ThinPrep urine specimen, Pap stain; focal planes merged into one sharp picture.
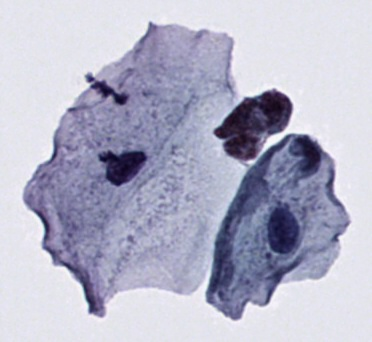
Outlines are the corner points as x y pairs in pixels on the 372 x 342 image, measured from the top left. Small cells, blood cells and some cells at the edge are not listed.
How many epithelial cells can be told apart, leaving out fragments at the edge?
Cells identified: 2 superficial squamous cells and 1 urothelial cell.
Urothelial cell at [294 106 282 92 266 89 254 97 242 100 218 127 218 137 226 141 243 133 268 135 286 129]
Superficial squamous epithelial cell at [224 33 208 29 193 31 181 25 150 25 141 40 127 54 101 68 89 88 61 117 54 134 54 151 51 158 39 166 24 189 24 203 46 225 42 248 48 251 56 264 75 276 84 289 91 313 97 317 105 316 106 303 118 291 138 287 156 287 176 293 195 291 205 280 218 257 224 235 224 223 244 175 237 161 252 162 264 146 263 130 248 123 237 111 238 89 232 76 234 41]
Superficial squamous epithelial cell at [309 135 294 133 265 152 256 165 247 171 227 209 216 235 212 273 206 290 209 303 227 317 240 319 249 303 260 307 267 305 276 287 284 281 321 278 328 273 340 255 340 235 350 225 350 215 334 191 334 159]